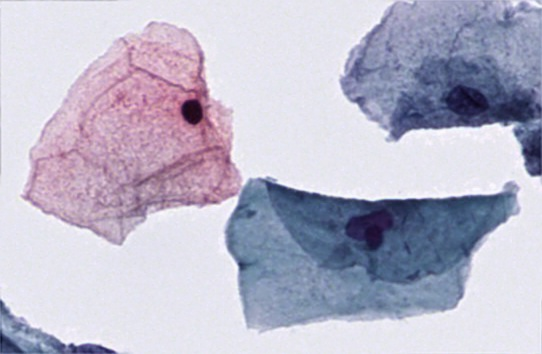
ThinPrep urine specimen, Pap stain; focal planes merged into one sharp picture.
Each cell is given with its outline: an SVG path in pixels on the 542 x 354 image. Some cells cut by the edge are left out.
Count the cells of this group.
2 superficial squamous cells.
- d="M160 21H153L141 33L122 35L81 73L63 104L45 123L29 154L31 171L22 197L48 215L69 225L93 231L114 245H121L127 235L153 211L185 205L205 207L229 201L243 185L239 170L231 161L233 113L227 105L213 98L207 89L205 59L196 38L189 31Z": superficial squamous epithelial cell
- d="M224 239L227 251L239 267L237 287L245 323L251 330L270 331L278 327L307 325L327 319H405L447 311L461 301L476 251L490 233L519 213V183L510 181L495 195L444 199H349L299 191L268 179H250L245 183L239 203L225 224Z": superficial squamous epithelial cell